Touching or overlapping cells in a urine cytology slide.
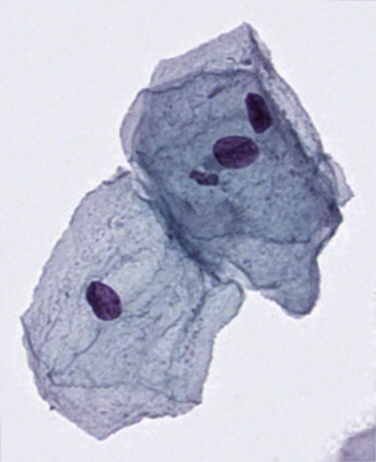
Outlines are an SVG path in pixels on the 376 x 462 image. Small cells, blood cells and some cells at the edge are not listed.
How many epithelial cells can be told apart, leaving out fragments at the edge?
In this view: 2 superficial squamous cells.
- d="M244 23L186 55L158 63L151 84L136 95L120 125V141L124 157L138 174L159 221L198 263L219 277L233 279L245 288L256 291L280 306L289 316L300 319L316 305L320 295V273L316 257L340 227L342 213L338 207L352 197V191L344 179L341 166L325 153L310 117L295 93L273 68L269 50L253 26Z": superficial squamous epithelial cell
- d="M130 169L115 172L79 203L70 219V225L54 247L42 271L31 305L22 316L23 344L38 393L57 412L96 439H108L116 430L135 425L147 417H179L198 407L202 402L216 335L233 320L246 297L242 283L220 264L204 256L198 248L188 227V209L172 193L150 186Z": superficial squamous epithelial cell